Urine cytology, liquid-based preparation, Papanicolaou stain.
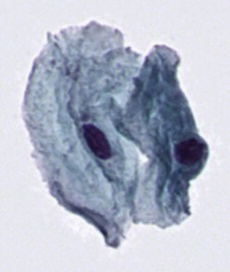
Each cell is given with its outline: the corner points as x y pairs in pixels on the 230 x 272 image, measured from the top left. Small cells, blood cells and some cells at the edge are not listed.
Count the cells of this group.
In this view: 2 superficial squamous cells.
- [91 22 83 26 69 27 49 38 33 63 21 113 31 136 33 160 52 196 65 209 85 218 98 229 110 247 117 248 121 246 125 230 133 220 133 206 141 177 139 153 145 153 139 144 158 68 150 57 143 57 126 45 117 28]: superficial squamous epithelial cell
- [157 46 147 54 133 90 115 118 115 124 149 159 137 172 131 206 132 219 138 224 175 226 187 219 191 212 189 184 208 161 209 148 197 131 189 102 179 88 179 56 167 46]: superficial squamous epithelial cell